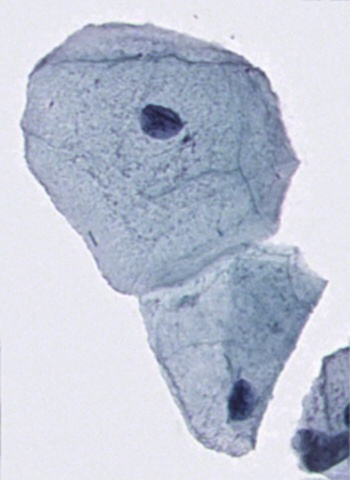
Urine cytology, liquid-based preparation, Papanicolaou stain.
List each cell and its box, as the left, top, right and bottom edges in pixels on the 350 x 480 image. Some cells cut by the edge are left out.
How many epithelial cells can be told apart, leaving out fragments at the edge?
2 superficial squamous cells.
Superficial squamous cells: left=21, top=22, right=299, bottom=296; left=139, top=244, right=327, bottom=458